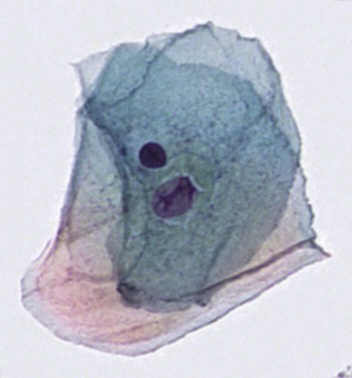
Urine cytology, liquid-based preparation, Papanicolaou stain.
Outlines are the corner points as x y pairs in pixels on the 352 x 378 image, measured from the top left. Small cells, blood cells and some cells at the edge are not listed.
- [261 42 252 37 241 37 234 31 212 29 182 40 174 55 154 51 146 44 121 43 104 55 98 72 84 85 74 121 74 167 56 235 44 247 41 256 28 267 22 279 23 305 56 337 105 353 139 357 224 317 233 309 256 299 293 272 329 258 327 251 316 241 312 225 314 216 304 193 304 175 300 167 302 143 298 127 284 101 279 73]: superficial squamous epithelial cell
- [117 41 96 47 77 60 70 59 69 63 76 72 84 116 110 147 122 175 124 218 107 237 107 250 117 272 119 292 127 308 140 315 169 317 197 312 224 294 235 281 257 272 278 254 279 244 273 234 294 195 299 164 298 149 289 124 277 103 246 71 210 64 150 40]: superficial squamous epithelial cell
2 superficial squamous cells.